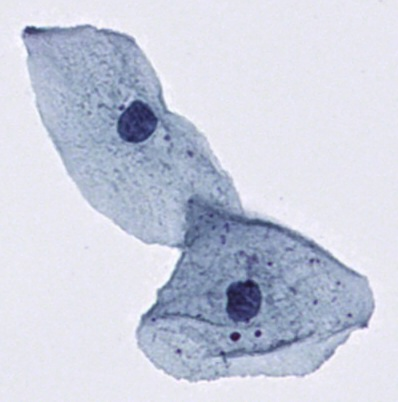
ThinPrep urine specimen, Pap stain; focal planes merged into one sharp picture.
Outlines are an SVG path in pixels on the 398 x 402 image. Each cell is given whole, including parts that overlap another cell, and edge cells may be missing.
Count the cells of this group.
Cells identified: 2 superficial squamous cells.
1. Superficial squamous epithelial cell: d="M26 27L23 31V43L27 49V68L35 91L37 110L67 171L86 200L99 213L145 243L177 248L204 259L220 254L228 246L231 232L245 218L241 201L230 177L212 153L207 139L193 123L165 107L161 84L138 44L119 31L99 29L91 25Z"
2. Superficial squamous epithelial cell: d="M136 335L139 348L153 365L171 377L183 381H216L226 377L307 375L317 371L353 331L368 325L375 309L371 286L362 274L345 267L332 254L297 231L265 217L246 215L239 209L223 207L211 201H195L189 209L187 234L177 264L167 283L158 291L154 305L141 317Z"